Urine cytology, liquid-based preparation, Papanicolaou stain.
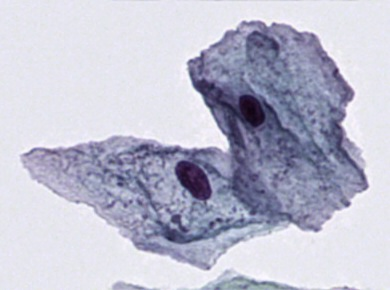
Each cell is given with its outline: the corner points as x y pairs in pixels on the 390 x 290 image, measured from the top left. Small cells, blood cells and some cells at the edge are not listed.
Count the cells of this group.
Cells identified: 2 superficial squamous cells.
- [239 23 200 56 189 59 187 70 190 81 205 99 209 111 228 139 235 164 233 188 241 201 260 215 315 233 330 216 345 208 358 193 367 189 363 153 343 128 345 109 355 93 341 76 332 58 326 54 316 34 297 31 285 23]: superficial squamous epithelial cell
- [21 157 22 165 35 180 65 199 93 207 106 222 111 223 123 237 131 239 141 250 173 257 181 263 188 263 204 271 211 271 223 253 241 241 275 233 289 227 293 222 291 213 259 169 237 150 226 151 217 147 186 149 119 135 99 143 83 143 73 147 39 147]: superficial squamous epithelial cell